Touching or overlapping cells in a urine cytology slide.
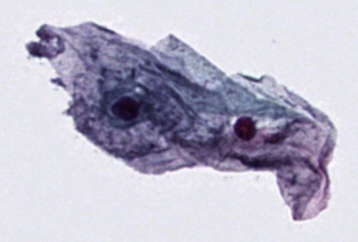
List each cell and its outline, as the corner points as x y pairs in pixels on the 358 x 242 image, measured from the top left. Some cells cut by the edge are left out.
1. Superficial squamous cell: [43 28 43 51 54 67 55 83 67 90 71 97 70 116 81 135 109 155 125 161 133 170 158 175 184 167 209 165 227 149 231 117 218 92 171 71 154 49 148 49 137 41 131 41 95 23 83 23 65 29 50 25]
2. Superficial squamous cell: [175 122 171 131 175 143 198 165 203 164 235 174 263 173 271 170 280 188 282 200 295 221 304 221 324 206 329 208 329 170 337 148 338 127 313 99 269 74 250 70 230 71 193 102]
In this view: 2 superficial squamous cells.